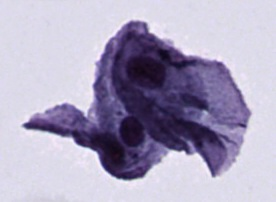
ThinPrep urine specimen, Pap stain; focal planes merged into one sharp picture.
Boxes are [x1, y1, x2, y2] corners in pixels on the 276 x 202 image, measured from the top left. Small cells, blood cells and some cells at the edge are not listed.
Superficial squamous cells: [94, 21, 250, 177]; [73, 59, 187, 182]
In this view: 2 superficial squamous cells.